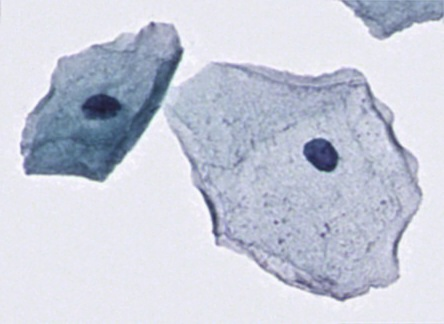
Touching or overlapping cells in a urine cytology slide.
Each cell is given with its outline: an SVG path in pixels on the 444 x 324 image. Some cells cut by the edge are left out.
- d="M172 25L162 22L148 24L138 34H122L111 42L96 44L78 54L64 56L56 62L48 93L30 112L20 141L24 170L28 175L82 176L95 182H102L109 177L160 110L172 76L181 62L182 45Z": superficial squamous cell
- d="M172 92L166 102V118L191 164L192 182L206 201L212 220V236L219 246L248 256L261 269L286 285L337 300H351L373 288H384L395 283L400 275L398 243L422 202V189L418 185V161L397 141L392 132L394 118L390 108L374 97L363 73L355 68H343L318 76H302L255 64L212 62Z": superficial squamous cell
Cells identified: 2 superficial squamous cells.